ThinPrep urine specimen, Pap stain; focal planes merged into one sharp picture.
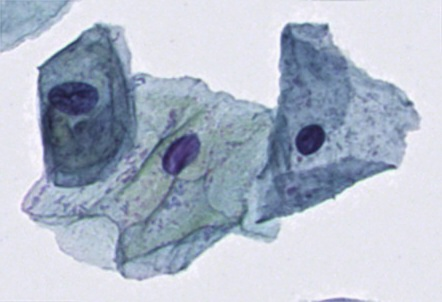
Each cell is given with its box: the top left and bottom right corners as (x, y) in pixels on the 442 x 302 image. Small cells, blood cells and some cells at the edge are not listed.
Superficial squamous epithelial cell at (37, 23), (137, 189)
Superficial squamous epithelial cell at (259, 23), (421, 219)
Superficial squamous epithelial cell at (21, 73), (285, 281)
In this view: 3 superficial squamous cells.